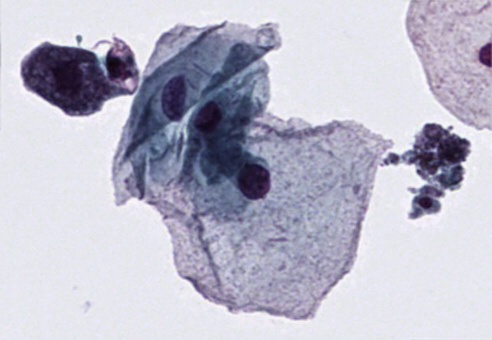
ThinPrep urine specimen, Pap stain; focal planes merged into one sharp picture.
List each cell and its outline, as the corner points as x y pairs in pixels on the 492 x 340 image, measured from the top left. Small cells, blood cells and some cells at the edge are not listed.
1. Superficial squamous epithelial cell: [20 64 21 80 27 91 69 116 85 118 94 115 110 98 116 98 120 94 113 81 100 68 97 57 85 49 43 42 28 52]
2. Superficial squamous epithelial cell: [243 42 233 44 222 70 198 98 188 124 190 145 218 185 231 182 240 171 245 131 250 121 263 111 270 95 269 72 263 58]
3. Superficial squamous epithelial cell: [274 26 265 22 249 25 180 23 163 34 143 67 132 105 113 150 112 190 117 209 124 210 122 208 146 196 174 189 188 182 226 150 253 112 267 60 284 43 281 33]
4. Superficial squamous epithelial cell: [222 84 205 95 190 112 186 121 184 144 176 164 172 168 161 164 151 166 142 199 158 208 172 238 177 273 206 300 236 314 264 312 293 320 310 320 314 318 327 293 353 266 376 169 379 162 393 163 397 160 396 156 390 152 389 141 369 131 360 122 335 120 312 126 300 118 281 120 236 93 230 86]
In this view: 4 superficial squamous cells.